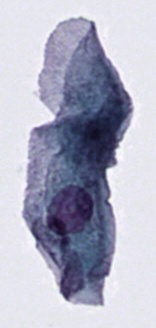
ThinPrep urine specimen, Pap stain; focal planes merged into one sharp picture.
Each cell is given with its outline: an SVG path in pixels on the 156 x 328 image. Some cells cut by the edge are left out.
Superficial squamous epithelial cell at d="M71 18L56 26L46 40L44 64L38 77V94L55 115V130L75 167L86 172L105 170L112 167L116 160L115 149L130 126L134 104L118 76V70L104 54L94 23L86 18Z"
Superficial squamous epithelial cell at d="M64 118L36 127L30 133L26 168L28 184L22 216L64 298L72 304L102 306L104 282L116 250V218L110 204V188L105 176V170L114 163V144L98 120Z"
In this view: 2 superficial squamous cells.